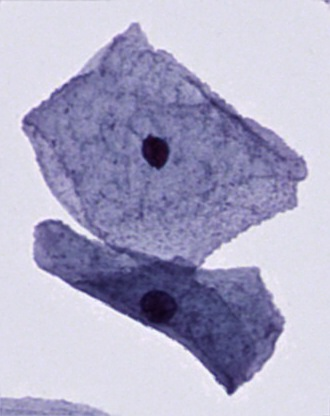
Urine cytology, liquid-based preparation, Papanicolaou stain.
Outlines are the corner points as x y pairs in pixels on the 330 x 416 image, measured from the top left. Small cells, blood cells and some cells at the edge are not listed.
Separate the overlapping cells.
2 superficial squamous cells.
1. Superficial squamous cell: [135 22 101 48 81 72 55 91 51 98 24 115 21 125 35 150 37 164 50 190 62 207 89 232 109 246 133 254 144 262 165 262 193 270 203 264 213 250 243 230 293 209 297 204 297 186 307 178 307 166 279 136 253 119 240 115 173 56 163 50 153 50 141 26]
2. Superficial squamous cell: [36 226 33 232 33 258 40 267 50 273 74 279 84 291 101 302 175 339 195 355 229 393 233 394 238 387 252 379 272 356 279 334 285 326 285 319 274 304 273 296 257 268 193 268 185 262 164 262 151 256 101 244 77 234 57 220 45 220]